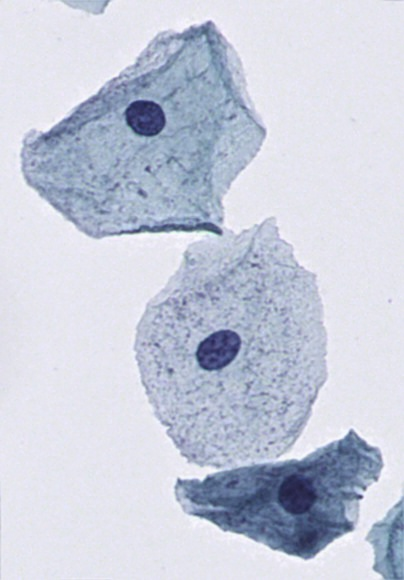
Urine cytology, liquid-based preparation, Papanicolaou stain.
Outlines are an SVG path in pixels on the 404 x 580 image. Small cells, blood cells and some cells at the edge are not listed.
1. Superficial squamous cell: d="M214 22H202L184 32H161L133 65L110 80L96 96L84 100L68 118L48 132L32 130L24 136L20 156L22 176L40 196L83 233L94 238H107L144 232L216 234L224 230L222 200L234 178L251 163L261 148L266 129L248 98L242 63Z"
2. Superficial squamous cell: d="M273 218L236 234L221 228L190 245L178 271L147 304L137 327L134 352L142 384L152 409L181 453L191 462L206 468L233 470L260 462H270L284 456L302 433L310 418L318 390L328 376L324 308L318 296L316 276L296 262L292 246L280 238L278 224Z"
3. Superficial squamous cell: d="M384 461L378 448L366 444L356 433L348 432L342 440L324 447L301 462L275 460L212 474L203 480L180 479L174 486V496L184 511L210 520L223 531L245 536L286 554L314 558L325 547L356 530L360 519L361 501L367 490L379 480Z"
Cells identified: 3 superficial squamous cells.